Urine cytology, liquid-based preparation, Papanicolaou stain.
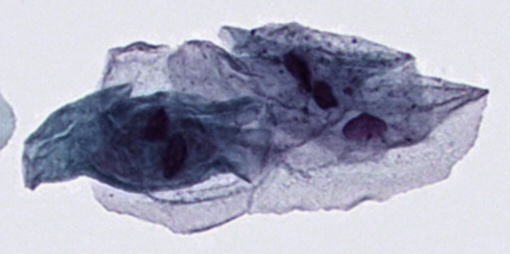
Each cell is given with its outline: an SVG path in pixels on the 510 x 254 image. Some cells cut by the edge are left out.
1. Superficial squamous cell: d="M219 31V39L225 47L231 69L247 78L256 93L269 101L273 145L280 153H288L311 141L328 137L357 113L371 115L381 126L388 148L403 149L422 141L444 122L453 110L451 104L440 105L434 101L429 84L418 73L415 60L409 53L395 51L360 37L335 35L291 21L268 23L257 29L226 25Z"
2. Superficial squamous cell: d="M168 55L167 68L171 92L186 116L239 144L280 147L288 141L292 131V110L285 90L277 80L267 76L241 54L219 42L195 41L182 45Z"
3. Superficial squamous cell: d="M488 91L483 87L459 85L425 77L417 71L411 57H401L389 67L370 71L336 68L325 74L312 91L272 97L267 102L269 142L262 167L251 182V212L283 214L293 211H349L361 203L385 201L403 191L433 185L447 179L479 136Z"
4. Superficial squamous cell: d="M224 129L211 107L193 96L169 90L173 53L168 46L138 41L126 47H115L107 53L100 91L57 109L27 139L21 158L23 183L29 189H37L45 183H61L79 177H91L99 183L129 193H162L191 187L228 167L227 154L222 143Z"
5. Superficial squamous cell: d="M96 123L85 173L100 184L93 188L98 202L113 213H125L137 219L159 223L182 235L202 233L251 211L253 187L269 169L273 159L271 133L267 128L235 123L221 111L183 93H162L146 99L129 98L113 105Z"
Cells identified: 5 superficial squamous cells.